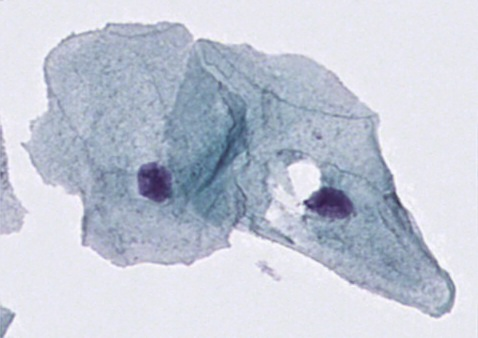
Urine cytology, liquid-based preparation, Papanicolaou stain.
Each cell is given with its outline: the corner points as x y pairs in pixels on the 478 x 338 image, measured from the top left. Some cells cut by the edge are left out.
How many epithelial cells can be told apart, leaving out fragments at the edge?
2 superficial squamous cells.
Superficial squamous epithelial cell at [181 23 162 21 152 25 107 24 97 31 85 31 63 39 50 51 43 63 49 108 31 124 31 136 27 145 29 159 46 184 82 199 85 208 81 224 82 243 119 267 132 267 137 263 193 264 227 246 231 229 249 212 248 196 239 178 249 148 245 109 238 98 226 90 206 67 195 49 193 35]
Superficial squamous epithelial cell at [196 38 189 48 165 129 164 158 173 189 180 201 217 224 288 251 368 293 391 300 428 318 435 319 446 314 457 296 456 282 423 240 396 195 388 160 379 143 376 111 346 90 345 84 334 72 311 58 302 55 260 53 245 45]